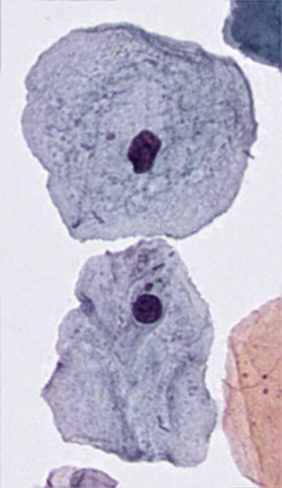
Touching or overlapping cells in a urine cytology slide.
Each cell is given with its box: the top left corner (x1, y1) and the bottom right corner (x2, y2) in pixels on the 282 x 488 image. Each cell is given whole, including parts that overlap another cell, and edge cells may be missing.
Superficial squamous epithelial cell at x1=21, y1=22, x2=257, y2=242
Superficial squamous epithelial cell at x1=41, y1=238, x2=219, y2=468
In this view: 2 superficial squamous cells.